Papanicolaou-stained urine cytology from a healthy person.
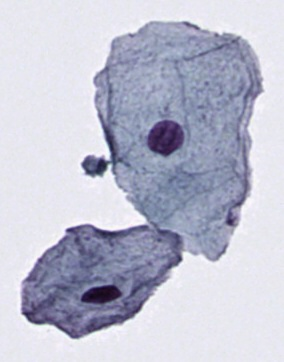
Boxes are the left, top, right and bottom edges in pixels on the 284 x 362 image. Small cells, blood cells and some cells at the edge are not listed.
1. Superficial squamous epithelial cell: left=94, top=21, right=264, bottom=261
2. Superficial squamous epithelial cell: left=20, top=225, right=184, bottom=337
Cells identified: 2 superficial squamous cells.